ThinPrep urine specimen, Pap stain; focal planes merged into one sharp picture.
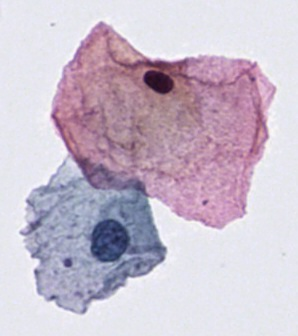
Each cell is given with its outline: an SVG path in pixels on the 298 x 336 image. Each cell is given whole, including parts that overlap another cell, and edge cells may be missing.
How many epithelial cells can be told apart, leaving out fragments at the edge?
In this view: 2 superficial squamous cells.
1. Superficial squamous epithelial cell: d="M95 25L79 44L72 61L63 68L51 106V122L66 144L71 158L80 165L93 186L100 188H137L150 198L169 206L179 217L211 228H223L245 215L253 171L263 158L265 144L269 139L267 114L275 98V87L255 62L245 58L195 56L173 62L153 60L143 56L107 22Z"
2. Superficial squamous epithelial cell: d="M73 156L54 173L47 184L35 188L28 196L22 236L24 245L37 262L35 284L40 296L61 309L85 314L94 301L113 296L131 279L144 276L159 266L167 256V249L155 226L147 194L135 176Z"